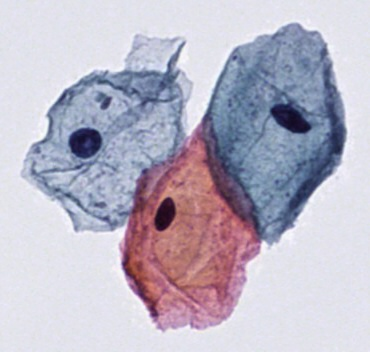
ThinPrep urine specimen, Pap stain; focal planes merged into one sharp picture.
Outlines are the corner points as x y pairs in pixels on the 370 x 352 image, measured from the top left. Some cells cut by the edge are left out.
Superficial squamous cell at [294 22 268 36 261 36 229 54 215 84 207 113 193 132 207 154 213 184 231 212 267 244 275 244 295 224 313 190 338 169 347 140 345 106 325 40 319 32 305 30 301 24]
Superficial squamous cell at [184 39 156 40 139 37 137 46 144 57 139 63 117 72 95 70 66 89 49 108 49 130 43 139 28 150 21 174 29 184 66 209 76 232 114 232 122 227 135 213 149 208 157 200 170 170 179 162 187 140 185 102 193 90 192 82 183 74 179 64 179 55 185 45]
Superficial squamous cell at [211 117 202 119 193 136 186 138 174 154 140 172 134 188 130 221 120 240 122 271 126 285 145 304 152 323 159 331 170 327 227 320 234 313 239 296 247 286 247 266 263 254 264 233 259 210 243 178 221 150 215 123]
In this view: 3 superficial squamous cells.